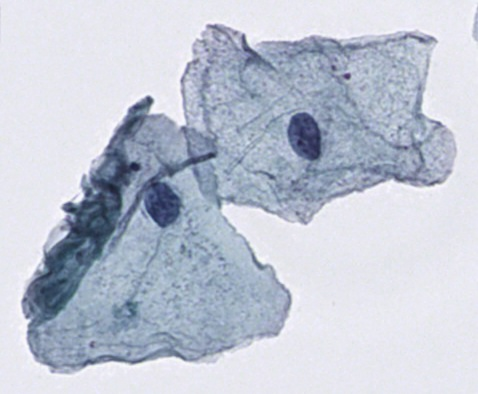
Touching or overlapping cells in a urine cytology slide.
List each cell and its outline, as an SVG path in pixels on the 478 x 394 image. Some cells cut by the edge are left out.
- d="M193 44L192 59L181 77V99L185 116L181 140L198 187L203 194L218 203L223 201L261 209L289 222L305 225L320 208L332 200L371 189L387 181L429 187L440 185L448 179L457 153L455 139L445 125L421 113L429 58L437 44L433 37L415 31H403L389 35L355 37L341 43L313 35L301 41H267L250 45L241 32L224 25L205 27Z": superficial squamous cell
- d="M150 97L139 100L132 106L104 151L93 161L81 183L84 199L79 203H70L63 207L67 215L57 223L47 238L43 249V261L22 297L21 309L30 321L27 329L28 346L38 362L54 373L73 375L95 363H143L164 357H177L190 363H213L228 351L243 349L257 339L279 335L291 309L293 299L289 289L279 282L271 266L255 256L246 238L222 213L223 194L216 142L211 135L177 125L169 116L155 112Z": superficial squamous cell
In this view: 2 superficial squamous cells.